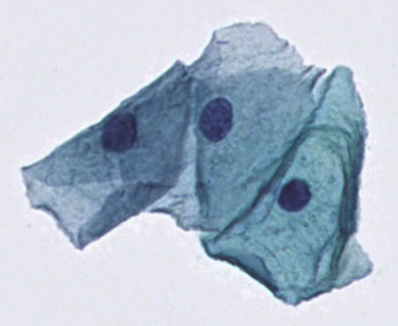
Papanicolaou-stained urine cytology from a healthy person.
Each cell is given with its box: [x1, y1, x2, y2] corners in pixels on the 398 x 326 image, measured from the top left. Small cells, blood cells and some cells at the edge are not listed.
- [125, 21, 325, 231]: superficial squamous cell
- [21, 63, 193, 249]: superficial squamous cell
- [201, 65, 371, 305]: superficial squamous cell
3 superficial squamous cells.